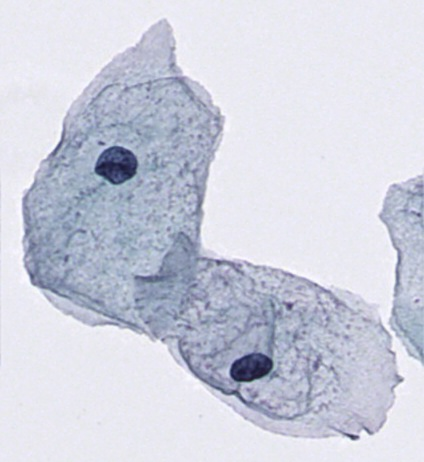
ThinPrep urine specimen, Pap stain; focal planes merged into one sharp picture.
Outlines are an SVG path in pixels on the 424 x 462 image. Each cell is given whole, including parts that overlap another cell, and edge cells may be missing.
1. Superficial squamous epithelial cell: d="M168 20L152 25L143 34L138 45L114 57L74 101L66 113L59 145L40 163L36 179L22 199L24 269L30 283L42 290L56 308L85 325H116L143 333L150 339H162L192 303L204 257L200 245V229L204 219L202 204L206 195L210 163L224 129V117L206 89L194 80L184 77L180 72L176 61L174 31Z"
2. Superficial squamous epithelial cell: d="M135 281L134 297L148 337L165 344L177 362L194 377H198L222 403L261 429L288 437L323 439L340 435L356 439L362 435H374L386 424L402 375L398 371L392 335L383 325L378 309L354 292L328 289L306 277L292 275L276 267H264L240 259H218L206 255L199 242L194 239H182L169 251L159 272Z"
2 superficial squamous cells.